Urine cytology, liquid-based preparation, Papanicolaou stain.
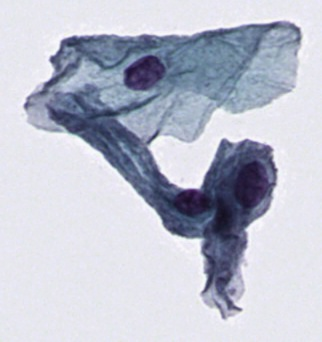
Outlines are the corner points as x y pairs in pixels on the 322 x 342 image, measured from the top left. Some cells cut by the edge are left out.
Superficial squamous cell at [301 28 289 21 259 21 191 35 181 40 168 53 162 63 161 72 182 91 199 92 226 114 245 117 281 96 296 91 293 89 300 75 303 45]
Superficial squamous cell at [267 25 258 23 228 29 210 29 188 37 68 37 51 58 54 70 52 77 27 97 25 115 35 128 52 133 73 133 100 151 107 151 115 145 146 149 158 135 194 141 204 131 213 111 229 101 267 35]
Superficial squamous cell at [52 108 51 116 89 154 121 176 173 236 195 243 206 240 220 228 226 207 225 194 217 188 181 189 170 182 150 144 97 90 86 85 75 97]
Superficial squamous cell at [222 141 219 143 215 160 206 173 203 188 215 205 214 224 219 227 245 229 249 223 265 214 273 201 273 191 279 177 273 151 268 145 255 141]
Superficial squamous cell at [246 202 217 210 210 216 204 228 204 274 207 283 202 297 210 312 220 321 231 320 247 308 242 309 241 297 250 265 251 234 255 215]
In this view: 5 superficial squamous cells.